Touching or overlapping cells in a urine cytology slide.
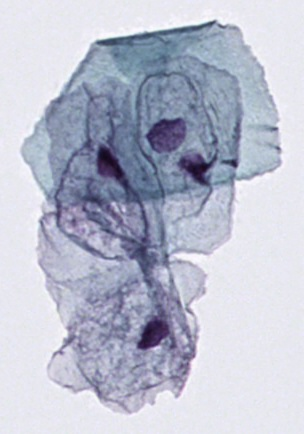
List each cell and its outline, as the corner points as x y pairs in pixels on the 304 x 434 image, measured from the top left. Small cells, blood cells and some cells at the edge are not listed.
- [238 25 210 21 191 27 101 39 91 44 84 60 61 94 47 107 20 149 22 159 31 168 45 193 48 207 61 212 80 212 90 223 114 235 141 262 151 255 211 253 225 244 232 233 235 181 276 171 282 163 278 109 268 89 264 69 245 44]: superficial squamous cell
- [50 100 44 115 55 152 51 193 58 218 64 225 80 236 132 253 149 253 163 247 212 252 228 239 243 132 239 77 232 67 211 59 165 54 159 58 148 59 127 77 89 78]: superficial squamous cell
- [94 187 84 199 74 205 48 205 38 226 36 258 46 277 46 288 56 302 60 320 68 331 60 349 50 357 46 370 50 379 68 391 82 393 88 389 93 390 102 405 108 409 132 414 150 404 160 393 168 391 176 397 183 393 190 376 192 361 198 353 200 336 198 317 188 306 205 293 206 275 193 263 171 259 164 243 162 220 153 203 132 193 111 197 102 187]: superficial squamous cell
In this view: 3 superficial squamous cells.